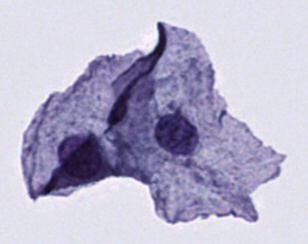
Urine cytology, liquid-based preparation, Papanicolaou stain.
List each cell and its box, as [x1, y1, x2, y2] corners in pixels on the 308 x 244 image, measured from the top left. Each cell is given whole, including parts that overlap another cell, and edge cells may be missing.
1. Superficial squamous cell: [20, 52, 154, 198]
2. Superficial squamous cell: [104, 22, 284, 224]
Cells identified: 2 superficial squamous cells.